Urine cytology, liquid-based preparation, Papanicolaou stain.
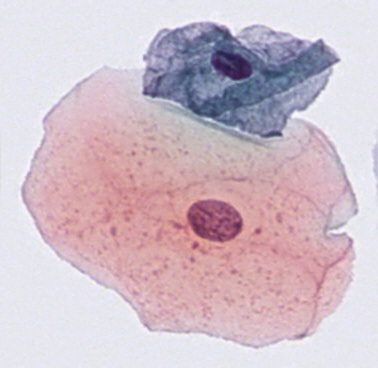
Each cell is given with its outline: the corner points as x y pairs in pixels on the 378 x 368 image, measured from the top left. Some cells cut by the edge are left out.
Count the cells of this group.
2 superficial squamous cells.
- [141 88 145 95 174 102 197 118 207 118 227 128 270 138 280 132 290 117 309 106 326 87 331 68 339 62 339 56 321 40 306 42 261 24 246 26 235 36 215 22 194 22 181 28 165 28 157 33 147 49 145 68 141 73]: superficial squamous cell
- [45 114 45 136 37 148 23 183 23 201 39 234 58 257 100 285 116 291 137 312 139 320 148 330 175 334 205 334 251 348 264 348 281 340 301 340 315 334 325 318 343 302 343 297 353 282 355 244 351 237 338 233 337 229 359 212 359 206 335 146 313 124 285 116 274 127 257 130 254 128 255 123 271 109 268 102 227 108 218 116 206 117 161 95 159 92 160 78 148 70 103 68 81 80]: superficial squamous cell